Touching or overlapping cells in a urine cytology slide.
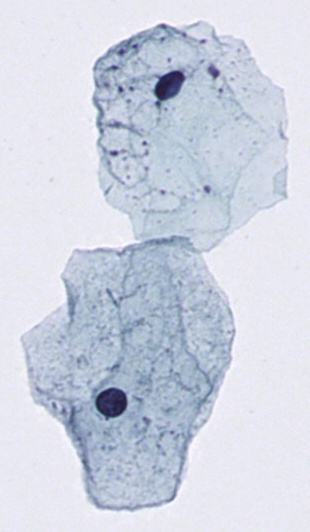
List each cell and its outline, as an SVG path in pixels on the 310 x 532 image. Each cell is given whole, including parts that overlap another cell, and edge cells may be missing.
- d="M158 24L111 47L95 63L93 106L97 111L99 130V188L113 208L128 215L133 223V234L139 242H180L195 252H207L229 233L243 226L251 216L286 198L285 96L279 87L261 73L248 47L239 38L219 36L210 24L193 22L181 28Z": superficial squamous epithelial cell
- d="M180 236L151 238L118 249L75 250L63 272V284L67 294L64 306L24 333L21 338L29 392L41 408L57 418L65 427L81 458L83 488L87 498L100 510L136 512L161 506L174 499L185 476L190 444L210 419L223 378L231 363L235 324L229 302L210 274L201 254L187 239Z": superficial squamous epithelial cell
In this view: 2 superficial squamous cells.